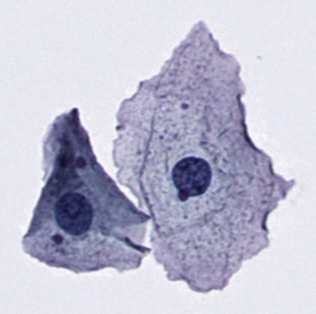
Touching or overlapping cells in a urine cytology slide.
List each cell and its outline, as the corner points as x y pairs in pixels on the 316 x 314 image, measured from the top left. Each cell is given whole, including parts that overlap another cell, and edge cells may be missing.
- [199 21 176 47 159 74 145 80 134 95 121 103 116 113 116 139 112 143 112 160 119 181 137 196 142 210 152 223 152 251 165 269 166 277 171 281 182 281 199 293 207 293 226 287 232 273 245 260 267 247 270 235 266 219 294 183 274 173 272 159 250 140 246 131 246 111 242 101 244 85 240 77 240 65 233 56 219 48 205 22]: superficial squamous cell
- [72 107 61 114 46 131 42 145 44 185 32 221 22 238 22 247 28 255 51 267 63 267 80 273 107 267 118 271 134 271 141 266 146 256 148 217 123 194 122 189 98 163 80 114]: superficial squamous cell
In this view: 2 superficial squamous cells.